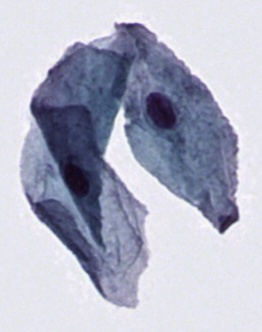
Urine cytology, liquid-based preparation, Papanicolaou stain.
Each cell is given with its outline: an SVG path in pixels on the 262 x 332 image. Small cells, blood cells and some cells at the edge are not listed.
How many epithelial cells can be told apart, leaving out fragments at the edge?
Cells identified: 3 superficial squamous cells.
Superficial squamous epithelial cell at d="M111 36L93 40L89 44L78 42L69 47L48 72L40 87L33 92L32 116L52 154L58 160L88 166L101 159L107 150L129 73L128 60Z"
Superficial squamous epithelial cell at d="M119 22L115 26L113 36L106 43L104 53L111 88L121 104L125 116V136L134 156L169 192L193 204L217 231L227 232L239 219L235 198L239 182V142L233 126L217 106L209 88L166 45L158 41L149 28L136 22Z"
Superficial squamous epithelial cell at d="M52 112L39 119L29 131L21 151V186L40 221L52 229L77 256L105 299L117 306L137 308L139 278L149 264V248L145 242L147 208L129 192L112 165L104 160L103 142L94 127L73 112Z"